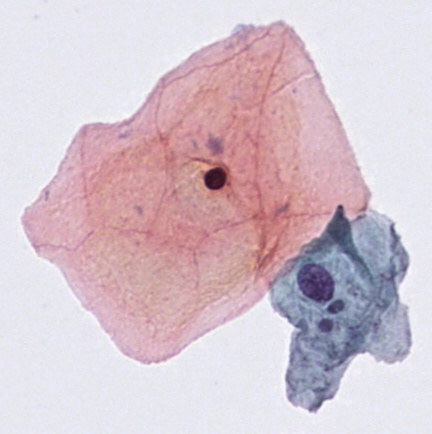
ThinPrep urine specimen, Pap stain; focal planes merged into one sharp picture.
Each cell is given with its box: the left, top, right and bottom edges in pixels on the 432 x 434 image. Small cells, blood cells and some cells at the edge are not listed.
1. Superficial squamous epithelial cell: left=22, top=21, right=372, bottom=365
2. Superficial squamous epithelial cell: left=268, top=209, right=412, bottom=411
In this view: 2 superficial squamous cells.